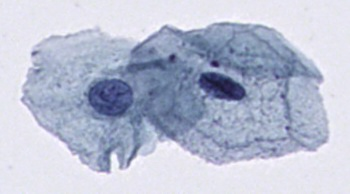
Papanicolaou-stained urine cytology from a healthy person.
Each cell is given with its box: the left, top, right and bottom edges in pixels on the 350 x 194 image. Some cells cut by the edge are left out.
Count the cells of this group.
In this view: 2 superficial squamous cells.
Superficial squamous cell at left=127, top=23, right=329, bottom=165
Superficial squamous cell at left=21, top=29, right=203, bottom=173